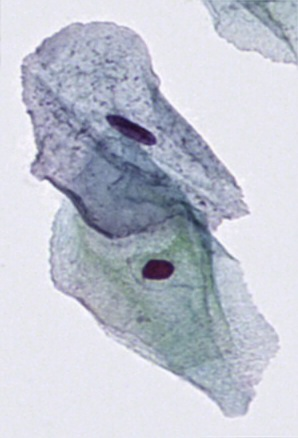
Papanicolaou-stained urine cytology from a healthy person.
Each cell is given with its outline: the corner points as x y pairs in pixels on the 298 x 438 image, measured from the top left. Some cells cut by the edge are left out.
Superficial squamous epithelial cell at [25 57 21 67 23 103 33 126 37 148 31 173 35 178 48 181 65 193 92 230 109 239 127 239 163 227 175 227 191 233 209 233 226 221 241 219 249 213 249 207 233 176 202 136 173 109 162 93 159 77 151 65 149 51 135 31 105 21 71 23 43 41]
Superficial squamous epithelial cell at [103 145 93 155 88 168 53 219 49 239 49 277 60 292 79 301 97 319 109 337 201 390 227 416 245 415 255 396 260 377 279 350 277 332 257 311 246 289 241 266 236 258 213 237 204 219 186 201 175 181 144 156 125 148]
Cells identified: 2 superficial squamous cells.